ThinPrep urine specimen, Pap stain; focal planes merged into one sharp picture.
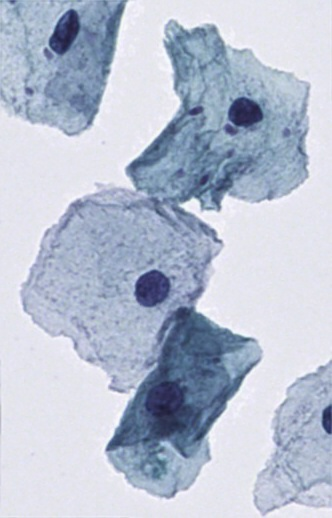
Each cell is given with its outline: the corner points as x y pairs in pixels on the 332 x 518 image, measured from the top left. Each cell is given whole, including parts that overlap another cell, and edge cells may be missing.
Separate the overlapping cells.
4 superficial squamous cells.
1. Superficial squamous cell: [2 3 2 111 30 123 58 127 68 135 80 135 87 130 98 113 108 83 126 3]
2. Superficial squamous cell: [169 21 164 30 164 47 172 62 174 91 181 98 182 105 165 130 145 148 140 157 126 167 127 177 140 190 166 203 176 205 198 199 202 210 208 213 216 213 226 195 242 201 269 201 282 198 302 185 308 177 309 164 304 145 308 133 309 84 291 73 264 66 250 49 227 47 217 28 211 23 186 29 176 21]
3. Superficial squamous cell: [107 185 100 187 94 194 76 199 59 221 42 235 40 253 22 285 20 299 25 312 48 335 70 338 78 355 85 361 102 367 107 373 111 390 116 393 128 393 150 377 174 367 185 353 189 339 200 325 200 316 196 313 197 301 210 282 212 261 224 244 212 227 188 211 146 193]
4. Superficial squamous cell: [192 309 180 309 170 319 160 348 160 360 135 391 119 427 106 445 106 457 111 465 124 473 131 485 163 499 174 497 195 481 202 465 210 459 208 434 214 421 225 410 249 372 262 359 262 347 256 339 232 333]